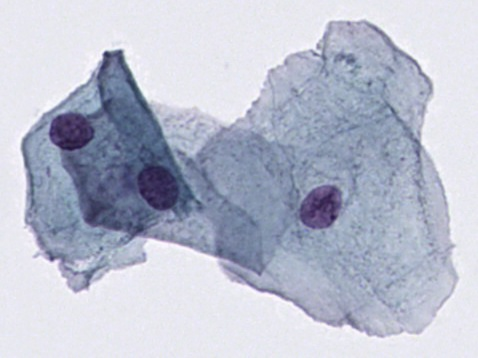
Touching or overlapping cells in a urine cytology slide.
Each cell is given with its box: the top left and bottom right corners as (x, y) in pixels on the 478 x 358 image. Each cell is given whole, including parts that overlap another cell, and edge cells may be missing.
- (67, 86), (296, 269): superficial squamous epithelial cell
- (21, 49), (183, 285): superficial squamous epithelial cell
- (179, 21), (457, 337): superficial squamous epithelial cell
Cells identified: 3 superficial squamous cells.